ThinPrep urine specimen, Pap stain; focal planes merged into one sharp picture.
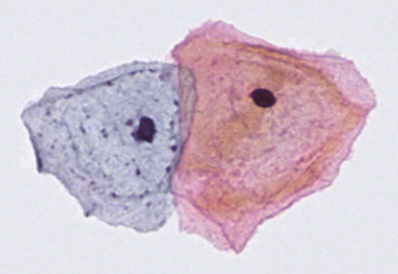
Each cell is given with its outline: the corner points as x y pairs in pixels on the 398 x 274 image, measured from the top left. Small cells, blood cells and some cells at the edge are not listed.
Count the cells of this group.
Cells identified: 2 superficial squamous cells.
- [211 21 184 36 169 53 173 68 173 93 177 103 175 133 179 149 175 163 169 171 167 186 182 232 198 235 221 251 241 253 261 223 279 215 295 201 326 189 337 179 341 164 350 155 353 143 377 104 377 97 354 63 334 51 310 53 278 47 223 21]: superficial squamous epithelial cell
- [24 108 21 117 31 137 37 171 51 173 81 203 87 217 97 217 108 225 128 227 141 233 153 233 170 219 177 207 177 200 184 193 189 176 189 139 197 108 197 85 190 70 173 61 131 61 91 75 76 85 51 87 40 99]: superficial squamous epithelial cell